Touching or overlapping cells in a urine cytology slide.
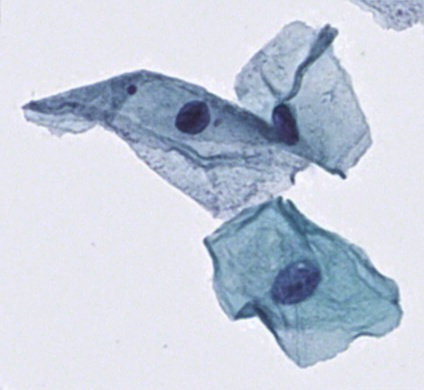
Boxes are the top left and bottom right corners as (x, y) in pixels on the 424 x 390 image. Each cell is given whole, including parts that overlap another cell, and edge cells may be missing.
Superficial squamous cell at (234, 21), (372, 177)
Superficial squamous cell at (22, 71), (310, 221)
Superficial squamous cell at (204, 199), (403, 367)
Cells identified: 3 superficial squamous cells.